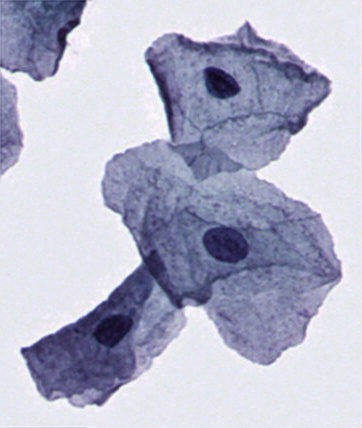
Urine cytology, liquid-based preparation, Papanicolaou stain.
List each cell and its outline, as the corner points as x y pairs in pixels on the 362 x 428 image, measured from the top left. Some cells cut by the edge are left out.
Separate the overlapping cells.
In this view: 3 superficial squamous cells.
1. Superficial squamous cell: [330 80 288 47 257 36 253 26 247 22 237 33 207 42 195 42 177 32 163 34 145 53 145 62 153 74 165 106 171 146 197 180 209 180 219 174 237 170 253 172 278 159 289 144 289 138 302 129 309 112 329 95 333 87]
2. Superficial squamous cell: [109 160 103 172 102 198 110 209 123 218 127 230 134 236 144 262 170 299 181 306 203 306 227 345 251 362 271 364 285 348 303 341 308 322 330 289 343 276 333 239 319 214 307 205 288 198 273 184 241 167 224 149 197 140 155 140 125 150]
3. Superficial squamous cell: [159 260 145 258 104 303 75 323 22 350 21 355 44 398 64 398 78 408 99 406 123 385 143 374 183 330 187 321 186 304 168 280 167 272]